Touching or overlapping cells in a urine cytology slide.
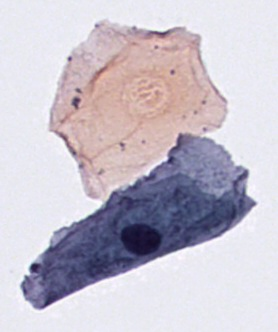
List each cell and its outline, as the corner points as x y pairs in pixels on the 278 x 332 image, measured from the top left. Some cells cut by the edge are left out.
- [198 35 185 28 154 32 103 20 96 24 86 41 71 52 58 82 57 94 49 113 49 128 60 137 76 160 83 189 88 197 103 200 111 192 143 180 154 184 169 183 179 174 179 167 174 160 178 144 208 135 223 124 229 110 227 100 207 75]: superficial squamous cell
- [249 172 232 161 229 152 211 139 186 134 177 141 167 160 155 168 151 175 113 192 94 214 53 232 49 248 31 264 29 274 23 279 22 294 33 308 43 310 95 282 123 274 149 260 221 236 246 217 256 204 247 192]: superficial squamous cell
2 superficial squamous cells.